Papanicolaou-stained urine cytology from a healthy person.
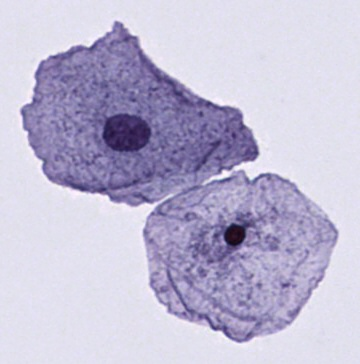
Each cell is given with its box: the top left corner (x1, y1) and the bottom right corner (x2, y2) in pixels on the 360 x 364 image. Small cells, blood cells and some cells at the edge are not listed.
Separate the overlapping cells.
2 superficial squamous cells.
Superficial squamous cells: x1=22, y1=23, x2=258, y2=206; x1=142, y1=170, x2=338, y2=342